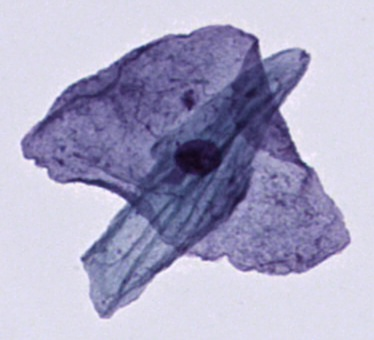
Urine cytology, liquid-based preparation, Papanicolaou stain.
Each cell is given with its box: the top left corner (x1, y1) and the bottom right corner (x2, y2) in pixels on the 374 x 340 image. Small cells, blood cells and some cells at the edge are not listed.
Superficial squamous cells: x1=21, y1=24, x2=281, y2=248; x1=79, y1=46, x2=354, y2=325
In this view: 2 superficial squamous cells.